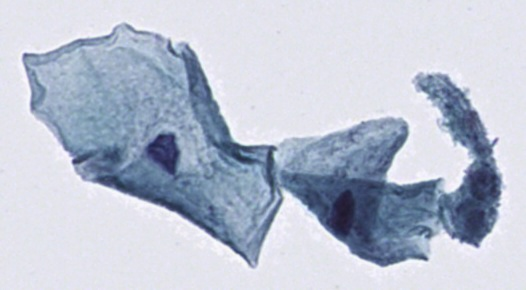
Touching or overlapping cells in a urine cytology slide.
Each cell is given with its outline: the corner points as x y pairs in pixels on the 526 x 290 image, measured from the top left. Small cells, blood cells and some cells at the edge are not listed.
1. Superficial squamous epithelial cell: [23 55 23 65 31 87 31 113 53 131 66 151 71 153 73 167 79 176 91 183 113 187 121 193 175 211 226 243 248 264 256 266 263 239 283 200 285 175 279 151 266 145 239 145 233 143 228 125 211 95 199 60 187 43 175 43 157 33 140 31 127 23 121 23 106 37 77 39 47 53]
2. Superficial squamous epithelial cell: [274 149 267 165 272 181 305 203 324 228 341 239 359 258 373 261 382 267 390 267 403 261 425 261 431 253 433 239 441 233 446 233 447 194 441 183 424 181 401 185 390 183 385 179 393 157 407 141 409 133 408 125 399 117 383 117 359 123 355 127 324 137 293 137]
Cells identified: 2 superficial squamous cells.